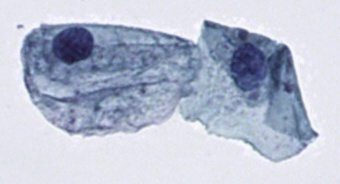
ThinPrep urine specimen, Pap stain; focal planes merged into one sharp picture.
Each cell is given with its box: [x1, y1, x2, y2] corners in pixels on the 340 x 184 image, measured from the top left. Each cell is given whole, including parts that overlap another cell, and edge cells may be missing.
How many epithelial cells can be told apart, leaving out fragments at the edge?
2 superficial squamous cells.
- [20, 24, 204, 136]: superficial squamous epithelial cell
- [178, 20, 316, 162]: superficial squamous epithelial cell